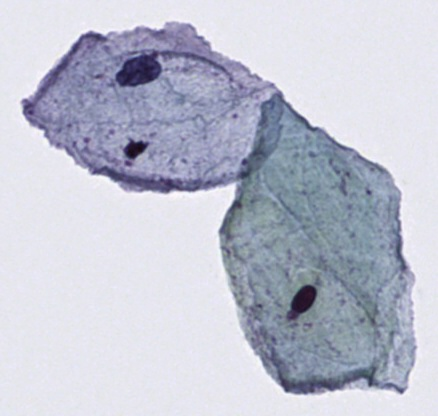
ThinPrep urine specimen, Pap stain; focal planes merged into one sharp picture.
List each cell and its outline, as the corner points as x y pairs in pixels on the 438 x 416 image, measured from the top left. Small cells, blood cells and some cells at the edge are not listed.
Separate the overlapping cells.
In this view: 2 superficial squamous cells.
- [21 105 29 124 39 128 49 144 68 153 81 167 93 174 111 178 125 191 158 194 222 188 253 177 279 145 289 110 277 88 238 62 213 51 192 25 183 22 170 22 160 30 141 26 125 32 85 33 45 74 36 92]: superficial squamous epithelial cell
- [273 100 265 109 253 152 236 184 233 202 219 227 221 259 243 334 272 379 289 394 325 394 334 390 386 390 403 394 409 385 415 365 417 346 413 332 411 288 415 276 403 257 403 238 399 222 401 193 391 174 384 167 337 143 328 134 309 124 282 98]: superficial squamous epithelial cell